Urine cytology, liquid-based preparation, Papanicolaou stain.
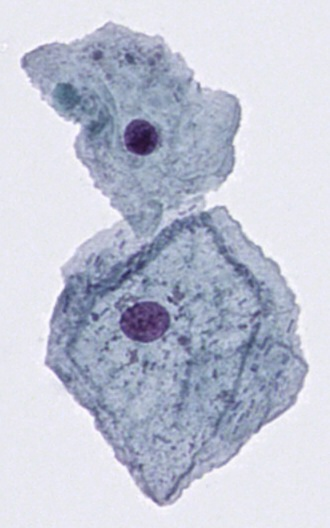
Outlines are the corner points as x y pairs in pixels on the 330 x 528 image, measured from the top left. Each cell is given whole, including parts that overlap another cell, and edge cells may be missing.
1. Superficial squamous epithelial cell: [31 51 21 61 23 70 55 112 81 126 75 140 75 152 90 172 95 186 108 197 113 208 137 234 151 240 155 247 162 244 179 224 198 215 205 206 206 193 220 187 232 172 237 162 233 140 241 120 239 100 229 92 209 90 197 83 187 62 169 50 161 37 140 34 119 23 107 22 93 33 69 44 55 42]
2. Superficial squamous epithelial cell: [221 204 185 214 150 238 132 224 119 222 87 240 61 268 65 285 55 304 49 325 46 367 59 376 74 399 89 410 95 419 96 428 109 443 119 462 128 469 137 488 159 506 171 506 190 483 229 462 261 426 292 407 309 371 297 334 299 306 293 291 283 278 279 266 246 237 239 223]
Cells identified: 2 superficial squamous cells.